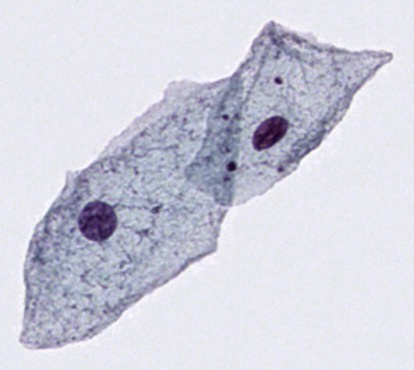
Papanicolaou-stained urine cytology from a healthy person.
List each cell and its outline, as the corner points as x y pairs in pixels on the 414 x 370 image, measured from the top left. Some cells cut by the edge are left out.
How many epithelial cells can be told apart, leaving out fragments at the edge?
Cells identified: 2 superficial squamous cells.
1. Superficial squamous cell: [392 55 387 51 345 51 322 43 305 31 285 29 275 21 267 24 251 43 250 51 236 72 217 84 202 143 185 169 187 183 209 195 213 201 227 207 247 202 264 193 295 171 306 154 311 153 339 125 358 89 390 62]
2. Superficial squamous cell: [236 78 228 77 210 83 169 83 163 99 113 138 92 164 81 171 67 173 63 190 45 217 34 227 23 269 25 313 19 336 22 346 27 349 60 349 77 341 87 341 115 323 131 305 176 278 191 264 215 253 225 213 235 203 237 194 235 171 241 153 237 115 241 89]